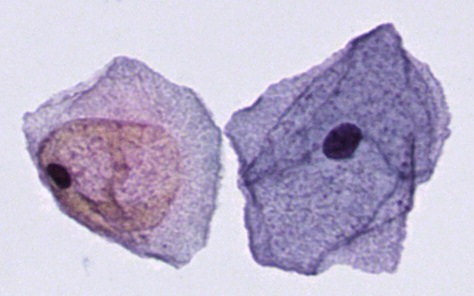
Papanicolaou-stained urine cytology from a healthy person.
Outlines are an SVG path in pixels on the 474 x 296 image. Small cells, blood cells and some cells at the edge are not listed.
1. Superficial squamous cell: d="M393 24H382L371 32L354 37L343 50L329 56L323 64L269 86L253 104L237 110L226 124L225 138L239 158L237 186L245 197L243 222L249 239V251L258 265L307 276H316L333 264H344L373 274H390L398 268L407 234V216L415 205V189L419 184L427 182L435 170L448 140L451 116L438 80L426 64L404 49L401 36Z"
2. Superficial squamous cell: d="M119 56L89 80L55 94L24 116L21 123L27 152L43 186L51 192L57 205L67 216L97 236L121 244L138 256L183 268L209 239L211 219L217 207L223 178L221 131L209 108L195 91L167 81L133 58Z"
2 superficial squamous cells.